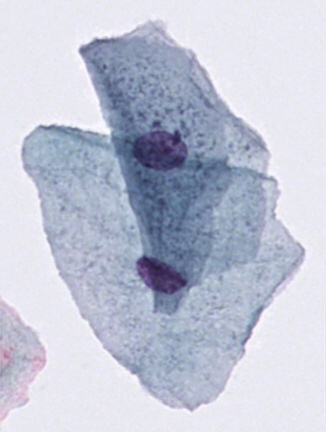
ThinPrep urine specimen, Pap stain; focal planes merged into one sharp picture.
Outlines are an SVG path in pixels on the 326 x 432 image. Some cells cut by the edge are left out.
- d="M161 21L124 39H98L83 44L80 55L97 92L103 120L117 148L127 185L133 195L142 231L143 249L153 278V311L171 316L186 292L197 286L203 278L222 274L234 266L254 264L259 258L265 236L264 185L270 168V149L263 135L236 117L222 103L213 80L197 63L194 53L168 32Z": superficial squamous cell
- d="M36 128L21 146V163L38 187L43 226L55 264L80 312L102 345L120 365L138 377L150 395L169 407L195 410L213 402L223 392L235 364L245 355L247 341L260 316L288 285L305 260L303 246L275 216V204L279 198L277 180L269 174L231 166L220 160L154 156L145 150L139 140H119L100 132H89L73 126Z": superficial squamous cell
2 superficial squamous cells.